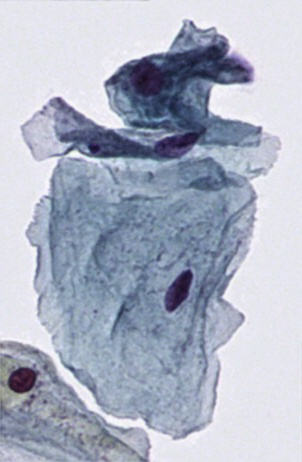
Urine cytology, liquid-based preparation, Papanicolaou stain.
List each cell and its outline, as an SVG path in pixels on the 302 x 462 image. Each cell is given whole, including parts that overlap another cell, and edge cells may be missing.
- d="M226 43L218 47L205 42L201 31L191 21L187 22L170 52L133 59L123 64L105 81V92L112 109L123 123L136 131L164 137L195 139L205 123L207 92L213 83V77L202 69V64L220 60L227 51Z": superficial squamous epithelial cell
- d="M22 127L24 142L33 159L71 156L83 160L110 177L140 178L181 185L201 192L229 190L234 187L236 189L242 184L264 181L275 171L282 153L280 137L273 131L255 125L159 122L140 128L108 130V127L100 125L85 103H68L55 95L47 97Z": superficial squamous epithelial cell
- d="M199 133L195 135L196 151L173 163H158L147 159H115L101 163H88L77 157L61 159L53 170L49 193L43 200V237L36 243L39 253L33 286L37 292V317L49 332L61 363L95 396L103 412L115 419H137L151 430L171 439H183L200 431L213 419L217 403V381L221 372V361L217 352L243 322L242 313L228 304L223 297V291L248 254L255 228L257 194L251 186V179L227 165L228 161L247 158L254 151L231 153L204 149L201 146Z": superficial squamous epithelial cell
In this view: 3 superficial squamous cells.